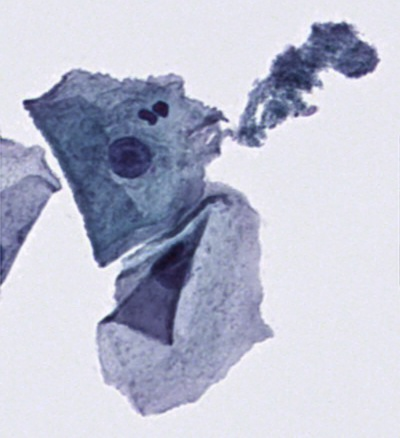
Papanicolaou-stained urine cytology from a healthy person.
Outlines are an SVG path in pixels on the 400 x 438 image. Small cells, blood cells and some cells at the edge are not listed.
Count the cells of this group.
Cells identified: 2 superficial squamous cells.
Superficial squamous cell at d="M179 75L115 79L103 73L74 69L68 71L48 92L24 102L25 110L62 165L76 207L84 217L94 259L99 265H109L138 243L177 234L198 208L204 185V169L220 155L222 142L226 137V121L224 115L217 110L184 95V83Z"
Superficial squamous cell at d="M219 181H203L180 192L172 209L168 239L156 247L132 254L124 261V267L114 281L116 305L96 329L103 381L126 395L135 411L141 415H159L178 405L198 400L212 383L223 379L249 348L274 335L260 315V302L264 293L260 281V215L252 209L241 192Z"